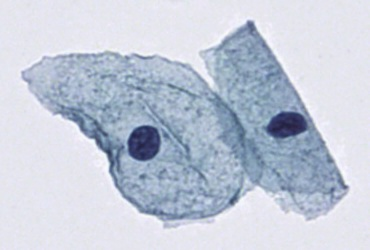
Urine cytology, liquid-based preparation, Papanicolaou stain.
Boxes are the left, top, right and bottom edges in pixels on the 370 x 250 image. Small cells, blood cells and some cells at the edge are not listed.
Superficial squamous cells: left=201, top=21, right=348, bottom=221; left=21, top=51, right=263, bottom=227
2 superficial squamous cells.